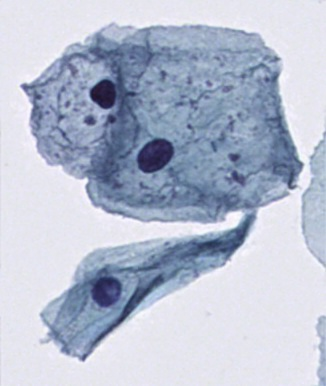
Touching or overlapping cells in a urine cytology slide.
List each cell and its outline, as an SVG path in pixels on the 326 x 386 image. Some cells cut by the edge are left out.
Superficial squamous epithelial cell at d="M103 31L93 33L83 43L69 45L40 78L22 85L33 105L29 128L37 139L38 152L46 162L63 168L78 179L109 177L118 163L129 157L145 139L139 118L140 102L133 87L144 67V58L125 54Z"
Superficial squamous epithelial cell at d="M107 34L103 52L108 67L123 89V95L109 124L107 139L92 159L87 177V194L96 206L109 214L147 223H219L232 211H253L277 202L290 192L303 171V161L287 128L285 109L279 95V75L283 63L275 51L264 44L260 35L203 25H155L145 29L116 27Z"
Superficial squamous epithelial cell at d="M253 213L244 218L242 224L227 231L173 239H146L126 245L99 248L87 255L77 266L70 287L48 303L41 312V319L48 327L58 350L67 357L87 359L106 336L127 319L161 297L187 287L209 271L225 265L248 237L255 221Z"
Cells identified: 3 superficial squamous cells.